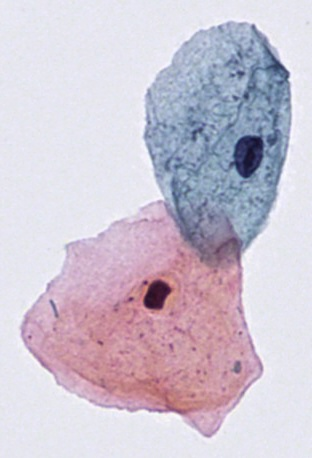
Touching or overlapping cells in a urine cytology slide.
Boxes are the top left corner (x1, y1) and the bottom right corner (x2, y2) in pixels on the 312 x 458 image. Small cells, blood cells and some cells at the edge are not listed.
- x1=144, y1=21, x2=292, y2=267: superficial squamous epithelial cell
- x1=20, y1=201, x2=264, y2=437: superficial squamous epithelial cell
Cells identified: 2 superficial squamous cells.